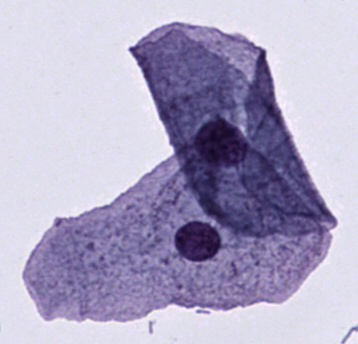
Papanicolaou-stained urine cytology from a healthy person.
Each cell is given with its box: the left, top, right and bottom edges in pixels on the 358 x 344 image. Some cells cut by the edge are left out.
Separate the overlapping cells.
In this view: 2 superficial squamous cells.
Superficial squamous cells: left=131, top=22, right=337, bottom=238; left=23, top=128, right=335, bottom=322